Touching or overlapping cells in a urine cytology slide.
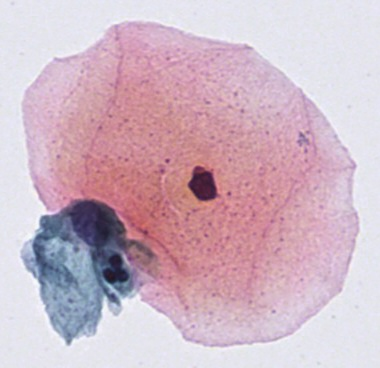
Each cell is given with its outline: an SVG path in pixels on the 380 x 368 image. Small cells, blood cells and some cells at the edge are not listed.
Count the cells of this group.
Cells identified: 2 superficial squamous cells.
- d="M52 60L27 90L22 103L28 168L34 188L49 211L69 221L91 246L97 273H101L109 258L116 254L122 255L134 272L138 294L144 302L170 318L188 341L218 348L271 342L290 336L340 292L344 286L360 227V220L352 204V178L356 168L354 160L322 112L282 72L266 62L253 48L246 44L192 36L152 22H121L109 27L101 39L88 50Z": superficial squamous epithelial cell
- d="M95 197L78 198L60 208L23 246V256L35 273L46 311L68 343H77L96 331L100 309L122 282L132 248L130 232L121 214L110 204Z": superficial squamous epithelial cell